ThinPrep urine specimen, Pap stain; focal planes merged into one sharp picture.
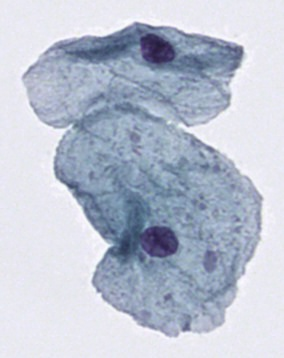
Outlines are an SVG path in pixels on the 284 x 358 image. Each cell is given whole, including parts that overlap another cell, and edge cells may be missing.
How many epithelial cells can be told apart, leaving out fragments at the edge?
2 superficial squamous cells.
Superficial squamous cell at d="M244 51L239 45L214 37L186 33L166 25L132 23L106 37L86 35L54 43L24 73L22 82L31 107L39 119L51 127L92 125L110 115L134 109L186 127H194L212 121L231 104L230 80L242 65Z"
Superficial squamous cell at d="M85 116L62 137L54 158V175L80 203L92 227L110 243V249L104 253L92 275L94 289L108 305L128 314L138 325L155 329L170 337L215 330L224 323L226 308L236 299L238 281L260 241L262 196L258 189L234 167L225 154L136 105H120Z"